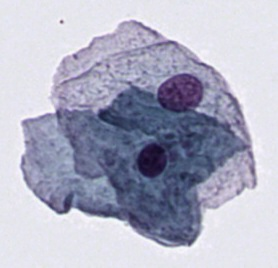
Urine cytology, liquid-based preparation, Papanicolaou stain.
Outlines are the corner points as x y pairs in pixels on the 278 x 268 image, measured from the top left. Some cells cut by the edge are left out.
- [65 56 55 73 51 92 52 104 57 110 60 126 73 146 83 157 97 162 104 169 110 170 128 163 171 194 199 198 199 192 239 158 251 154 251 138 235 94 220 73 200 61 180 43 163 37 135 20 127 20 119 23 113 34 99 36 82 50]: superficial squamous cell
- [23 120 21 130 25 139 25 150 21 156 21 172 24 182 34 195 58 214 81 210 89 216 109 216 125 220 141 235 167 248 191 245 201 234 204 211 230 200 257 182 255 161 249 142 219 121 203 114 169 112 145 92 129 90 107 112 101 114 85 108 63 108 53 114]: superficial squamous cell
2 superficial squamous cells.